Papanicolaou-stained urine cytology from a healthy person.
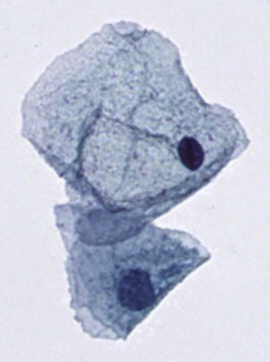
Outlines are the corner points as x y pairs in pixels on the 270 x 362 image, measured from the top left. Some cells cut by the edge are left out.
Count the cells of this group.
2 superficial squamous cells.
- [131 21 108 23 100 32 56 58 31 87 23 103 21 132 39 155 64 178 69 205 81 221 83 238 93 245 111 245 127 238 147 220 157 218 207 185 225 165 241 155 249 144 247 134 229 109 211 105 196 92 182 67 179 52 174 44 158 32 144 29]: superficial squamous cell
- [55 207 57 226 63 234 69 253 65 268 69 281 71 309 77 323 95 338 119 341 125 339 173 287 209 259 208 250 186 231 151 225 132 209 79 209 71 203]: superficial squamous cell